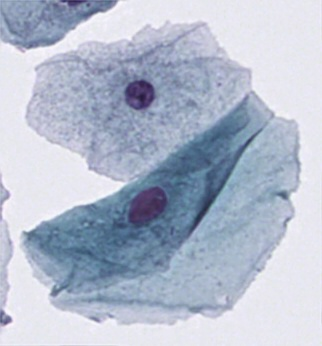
ThinPrep urine specimen, Pap stain; focal planes merged into one sharp picture.
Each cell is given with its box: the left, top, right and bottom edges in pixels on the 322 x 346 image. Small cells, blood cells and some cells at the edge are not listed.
Superficial squamous cell at left=24, top=21, right=252, bottom=182
Superficial squamous cell at left=21, top=93, right=301, bottom=325
In this view: 2 superficial squamous cells.